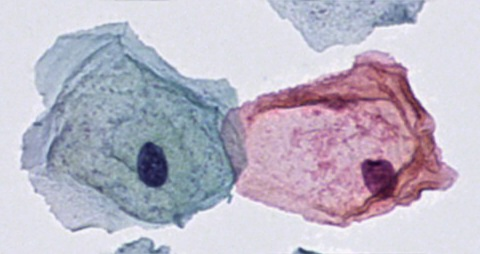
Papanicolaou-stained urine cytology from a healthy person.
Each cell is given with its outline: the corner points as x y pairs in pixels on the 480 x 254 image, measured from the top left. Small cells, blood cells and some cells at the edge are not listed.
Superficial squamous cell at [58 39 51 50 38 60 34 68 37 90 48 108 39 115 21 143 22 155 19 164 20 169 26 172 29 181 44 197 63 228 70 231 105 232 115 236 122 233 186 228 198 213 214 209 229 199 236 178 222 153 218 128 228 111 242 105 236 87 230 81 204 80 172 66 150 48 126 22 88 28]
Superficial squamous cell at [458 173 444 163 440 147 434 139 434 118 416 99 408 83 406 68 384 51 364 51 358 54 351 67 344 71 322 75 303 85 265 93 228 111 218 128 222 153 236 178 237 194 278 211 298 213 317 225 350 227 360 221 389 214 400 207 412 206 429 191 442 191 452 187 458 180]
In this view: 2 superficial squamous cells.